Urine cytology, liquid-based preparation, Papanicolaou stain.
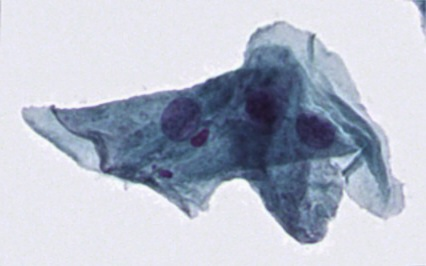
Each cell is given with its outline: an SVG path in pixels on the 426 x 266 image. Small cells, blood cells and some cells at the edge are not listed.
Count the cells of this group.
In this view: 2 superficial squamous cells.
1. Superficial squamous epithelial cell: d="M305 75L303 67L293 56L277 53L261 65L246 63L235 71L217 75L179 91L152 93L95 107H27L21 115L31 129L81 166L121 181L147 185L195 219L207 211L212 195L223 182L237 177L250 180L277 158L294 150L295 134L292 122L302 105Z"
2. Superficial squamous epithelial cell: d="M257 29L249 38L245 63L241 69V115L228 128L227 142L238 169L257 191L268 211L279 225L298 241L317 237L337 213V207L344 195L381 219L400 214L405 207L403 183L391 172L387 135L364 108L338 54L327 49L310 31L295 29L285 21L273 22Z"